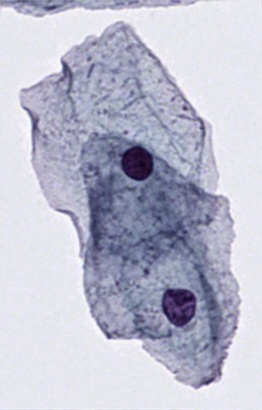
Papanicolaou-stained urine cytology from a healthy person.
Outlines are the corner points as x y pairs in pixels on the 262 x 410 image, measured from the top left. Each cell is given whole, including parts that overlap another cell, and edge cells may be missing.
- [115 21 99 36 88 37 79 46 68 50 61 61 60 71 31 87 25 87 19 95 19 101 33 125 31 164 43 194 53 209 71 217 79 227 83 238 83 255 125 263 140 273 147 273 169 261 185 231 206 220 216 198 219 169 211 147 209 123 191 107 163 63 145 46 132 26 124 21]: superficial squamous epithelial cell
- [100 137 87 148 84 164 89 233 83 251 83 287 90 312 108 338 139 340 145 351 165 365 181 383 190 387 206 387 217 383 237 333 241 307 239 287 229 264 231 245 235 239 229 199 203 191 199 185 138 143 124 137]: superficial squamous epithelial cell
In this view: 2 superficial squamous cells.